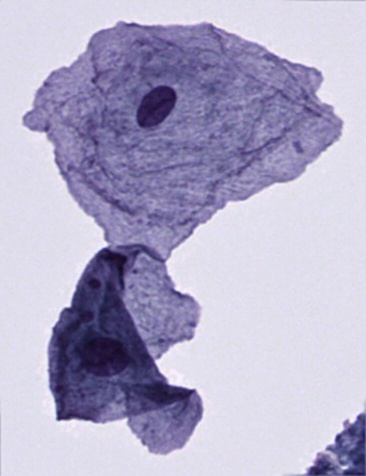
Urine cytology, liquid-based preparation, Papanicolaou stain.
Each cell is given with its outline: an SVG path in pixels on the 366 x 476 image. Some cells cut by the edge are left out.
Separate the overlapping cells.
4 superficial squamous cells.
1. Superficial squamous epithelial cell: d="M35 92V108L45 122V132L55 152V163L76 203L101 226L110 245L133 254L147 252L162 261L199 224L208 220L225 203L245 200L267 186L299 178L306 167L343 132V122L335 110L317 98V89L323 80L317 69L277 57L258 44L222 31L209 22L189 26H141L132 22H120L112 28L99 30L90 38L86 51L72 65L51 72Z"
2. Superficial squamous epithelial cell: d="M123 237L101 247L84 261L70 284L69 297L73 308L90 324L102 329L132 362L142 368L152 369L160 354L184 347L197 334L204 322L205 311L179 288L164 254L156 244L139 236Z"
3. Superficial squamous epithelial cell: d="M139 248L105 249L116 257V263L97 265L84 275L70 306L61 312L49 343V387L57 402V418L60 420L79 418L105 424L123 418H140L162 407L170 396V386L155 366V360L137 332L132 315L119 296L123 274L134 257L141 252Z"
4. Superficial squamous epithelial cell: d="M138 373L128 382L125 390L127 422L133 434L149 452L163 456L186 444L203 416V401L193 389L170 385L156 368Z"